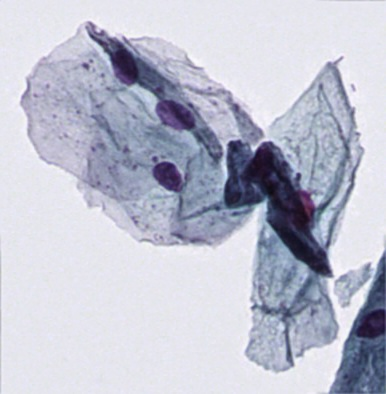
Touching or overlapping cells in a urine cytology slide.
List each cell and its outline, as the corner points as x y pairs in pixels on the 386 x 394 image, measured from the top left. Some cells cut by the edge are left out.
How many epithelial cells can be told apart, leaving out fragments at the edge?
In this view: 3 superficial squamous cells.
- [84 23 78 34 37 62 27 77 27 89 21 99 21 107 27 114 27 136 45 162 57 165 75 176 87 201 94 207 103 208 133 239 154 245 221 245 247 224 252 208 261 201 260 197 251 199 245 196 242 190 248 184 245 169 251 158 251 147 263 141 263 134 252 121 248 109 199 69 185 52 156 37 123 39 92 23]: superficial squamous epithelial cell
- [335 63 327 63 297 103 271 124 271 139 258 147 249 168 249 177 261 189 268 211 324 248 330 246 341 229 345 207 351 199 355 183 355 171 365 153 355 121 355 111 347 99 339 66]: superficial squamous epithelial cell
- [267 214 265 221 259 225 257 249 251 271 253 323 245 354 262 368 283 373 289 370 296 358 305 351 333 343 339 335 339 327 329 290 329 278 333 271 324 250 290 223]: superficial squamous epithelial cell